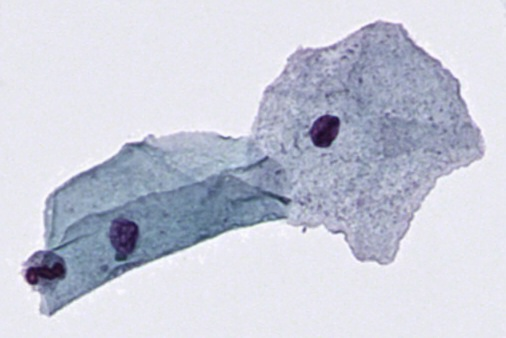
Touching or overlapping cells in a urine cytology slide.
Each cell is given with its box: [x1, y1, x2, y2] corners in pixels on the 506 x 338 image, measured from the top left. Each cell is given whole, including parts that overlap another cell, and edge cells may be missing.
- [249, 21, 485, 265]: superficial squamous cell
- [41, 131, 289, 309]: superficial squamous cell
In this view: 2 superficial squamous cells.